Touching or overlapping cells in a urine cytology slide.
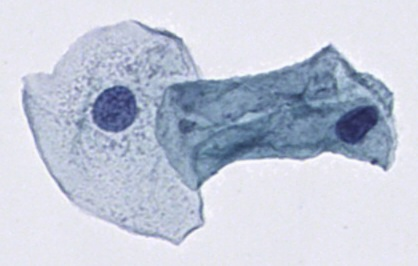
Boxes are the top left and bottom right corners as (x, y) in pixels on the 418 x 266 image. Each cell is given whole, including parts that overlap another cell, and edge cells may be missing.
1. Superficial squamous cell: (21, 19), (205, 245)
2. Superficial squamous cell: (155, 45), (397, 189)
In this view: 2 superficial squamous cells.